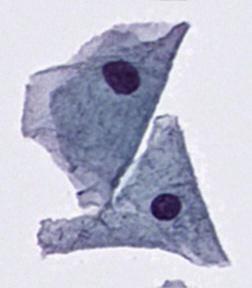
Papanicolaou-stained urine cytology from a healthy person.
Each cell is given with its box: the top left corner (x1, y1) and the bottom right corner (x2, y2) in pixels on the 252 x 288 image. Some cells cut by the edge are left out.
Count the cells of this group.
In this view: 2 superficial squamous cells.
Superficial squamous cell at x1=22, y1=22, x2=190, y2=210
Superficial squamous cell at x1=36, y1=114, x2=230, y2=268